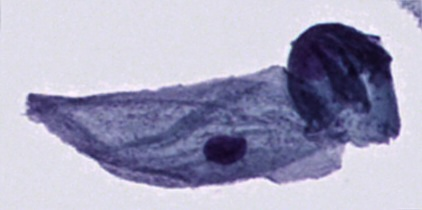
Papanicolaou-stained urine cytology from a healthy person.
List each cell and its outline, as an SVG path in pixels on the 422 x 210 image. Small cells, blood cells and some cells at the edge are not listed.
- d="M299 35L289 48L287 83L293 103L318 136L340 145L348 141L358 147L393 141L401 130V118L391 75L392 58L378 36L341 23H320Z": superficial squamous cell
- d="M346 142L345 133L337 123L334 109L317 87L279 65L241 77L211 79L193 85H171L154 91L89 97L30 95L25 103L27 115L31 120L45 125L50 132L100 162L109 172L121 179L167 189L227 185L253 177H264L275 183L319 179L341 167Z": superficial squamous cell
Cells identified: 2 superficial squamous cells.